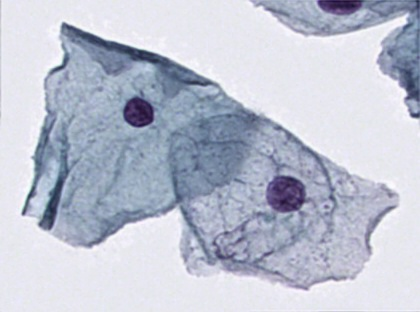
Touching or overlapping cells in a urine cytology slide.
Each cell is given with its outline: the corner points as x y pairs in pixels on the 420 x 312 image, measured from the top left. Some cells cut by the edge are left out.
- [61 26 60 41 64 56 44 80 46 116 34 152 32 187 22 210 26 216 34 217 41 229 74 247 93 248 119 231 124 224 166 215 176 206 201 200 239 177 254 148 256 130 262 117 229 98 213 80 190 71 176 61 153 52 104 40 71 24]: superficial squamous cell
- [174 136 168 149 168 166 184 224 180 256 186 270 194 276 211 276 218 270 225 270 230 274 262 278 267 282 306 290 326 280 352 280 360 274 372 256 370 236 373 230 400 202 398 194 385 185 352 175 326 156 308 148 296 136 267 117 248 112 240 106 192 121]: superficial squamous cell
2 superficial squamous cells.